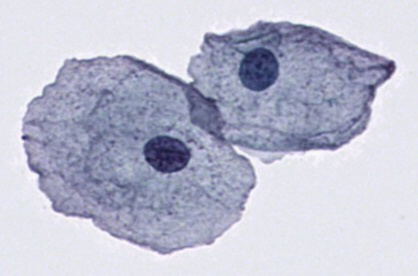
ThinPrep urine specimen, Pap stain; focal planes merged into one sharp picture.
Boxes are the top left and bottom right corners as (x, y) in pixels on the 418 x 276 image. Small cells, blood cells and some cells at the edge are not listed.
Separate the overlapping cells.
Cells identified: 2 superficial squamous cells.
Superficial squamous epithelial cell at (187, 22), (395, 158)
Superficial squamous epithelial cell at (21, 56), (257, 254)